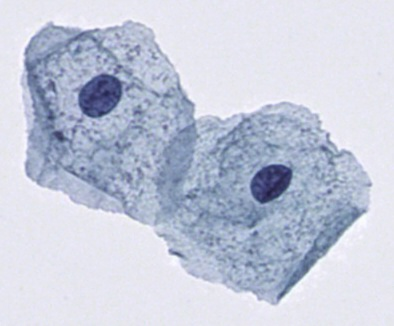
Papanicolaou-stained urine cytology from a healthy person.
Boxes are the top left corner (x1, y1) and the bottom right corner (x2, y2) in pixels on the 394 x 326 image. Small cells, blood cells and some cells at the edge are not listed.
Superficial squamous cells: x1=23, y1=21, x2=199, y2=225; x1=153, y1=103, x2=371, y2=305
2 superficial squamous cells.